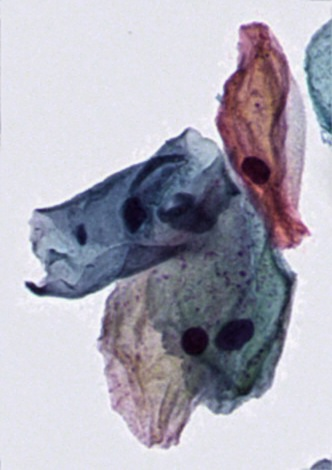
ThinPrep urine specimen, Pap stain; focal planes merged into one sharp picture.
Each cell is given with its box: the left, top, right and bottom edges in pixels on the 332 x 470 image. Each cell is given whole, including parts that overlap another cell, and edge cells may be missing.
1. Superficial squamous epithelial cell: left=216, top=23, right=310, bottom=249
2. Superficial squamous epithelial cell: left=30, top=127, right=242, bottom=299
3. Superficial squamous epithelial cell: left=147, top=192, right=295, bottom=417
4. Superficial squamous epithelial cell: left=101, top=154, right=255, bottom=448
Cells identified: 4 superficial squamous cells.